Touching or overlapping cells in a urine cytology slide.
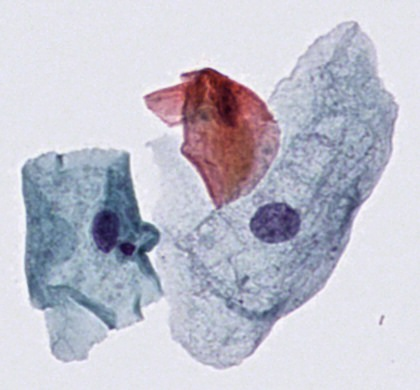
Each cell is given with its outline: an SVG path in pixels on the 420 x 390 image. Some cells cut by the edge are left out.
1. Superficial squamous epithelial cell: d="M206 67L184 74L178 84L150 93L144 101L163 122L171 127L180 125L182 127L181 155L196 169L216 205H228L255 188L272 169L281 149L282 131L267 104L253 90L216 69Z"
2. Superficial squamous epithelial cell: d="M354 21L338 24L326 35L318 37L299 59L291 74L275 86L270 96V104L250 113L239 109H225L191 116L182 127L183 139L178 149L179 156L176 159L165 157L156 145L160 166V195L152 217L160 233L156 263L163 293L170 303V330L172 337L204 365L225 368L242 362L261 344L276 320L314 297L326 285L346 249L355 215L386 169L392 155V134L398 117V105L379 77L378 59L372 41Z"
3. Superficial squamous epithelial cell: d="M122 149L92 147L69 153H44L26 162L22 167V194L26 204L24 266L28 279V295L32 306L46 311L50 348L61 361L85 359L90 347L108 331L122 329L140 321L142 309L158 300L162 294L160 280L148 258L149 250L158 243V231L140 216V207L132 184L130 155Z"
In this view: 3 superficial squamous cells.